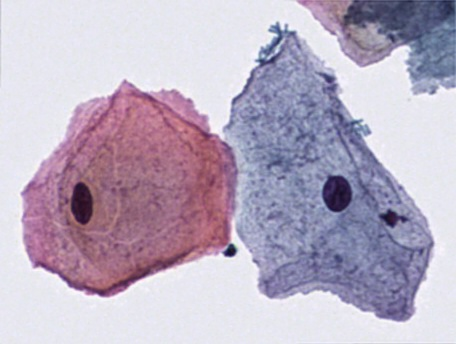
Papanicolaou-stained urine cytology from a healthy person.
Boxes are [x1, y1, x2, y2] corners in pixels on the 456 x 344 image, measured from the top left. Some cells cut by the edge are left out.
Superficial squamous cells: [218, 32, 434, 322]; [22, 80, 238, 296]
In this view: 2 superficial squamous cells.